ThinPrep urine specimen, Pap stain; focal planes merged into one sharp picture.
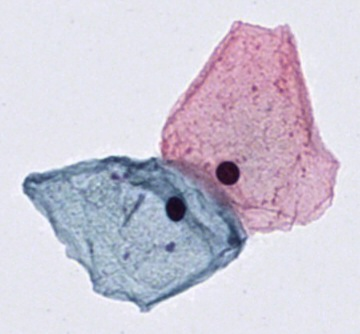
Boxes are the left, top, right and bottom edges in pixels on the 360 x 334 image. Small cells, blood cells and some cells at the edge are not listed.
Superficial squamous cells: left=158, top=21, right=340, bottom=235; left=22, top=157, right=248, bottom=311
In this view: 2 superficial squamous cells.